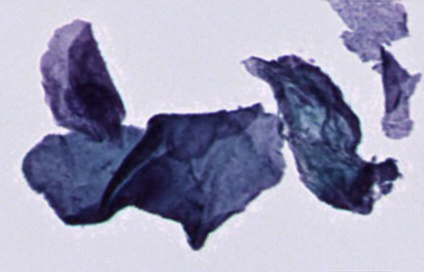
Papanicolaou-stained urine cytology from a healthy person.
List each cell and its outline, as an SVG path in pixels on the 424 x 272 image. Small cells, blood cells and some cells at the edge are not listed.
1. Superficial squamous cell: d="M68 22L53 33L40 58V74L48 106L55 121L92 140H112L124 127L126 108L98 50L91 25L84 20Z"
2. Superficial squamous cell: d="M246 58V70L266 83L274 96L284 133L295 155L298 174L308 190L333 208L370 214L377 197L394 188L398 178V166L391 158L371 164L361 158L358 147L362 141V125L329 75L297 56H283L276 60H264L254 56Z"
3. Superficial squamous cell: d="M286 134L281 119L268 112L262 104L202 114L161 113L150 116L144 130L126 126L106 138H94L76 132H54L44 136L24 156L22 172L30 188L45 198L64 223L71 226L100 224L124 208H135L176 221L184 228L190 248L199 251L205 246L206 238L212 230L244 210L261 191L280 182L286 168L282 155Z"
3 superficial squamous cells.